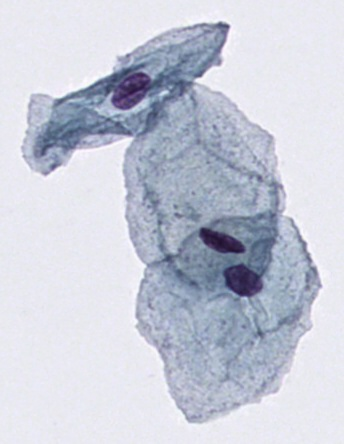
Urine cytology, liquid-based preparation, Papanicolaou stain.
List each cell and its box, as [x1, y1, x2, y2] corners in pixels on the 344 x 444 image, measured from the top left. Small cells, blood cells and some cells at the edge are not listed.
Superficial squamous cell at [22, 22, 230, 174]
Superficial squamous cell at [122, 80, 286, 296]
Superficial squamous cell at [134, 214, 322, 424]
Cells identified: 3 superficial squamous cells.